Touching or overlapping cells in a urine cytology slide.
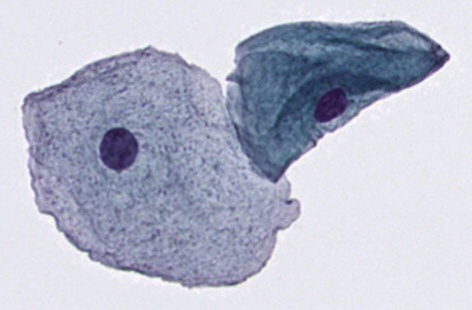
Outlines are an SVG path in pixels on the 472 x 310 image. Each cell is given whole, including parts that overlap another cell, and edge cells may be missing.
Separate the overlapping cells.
Cells identified: 2 superficial squamous cells.
1. Superficial squamous cell: d="M448 53L430 37L402 21H298L277 25L254 34L237 45L234 51L236 65L226 79V103L235 119L242 149L256 171L267 179H279L290 164L313 149L322 137L344 127L369 104L420 83L448 61Z"
2. Superficial squamous cell: d="M24 98L22 125L29 143L28 168L39 211L52 216L59 231L75 247L95 262L110 269L134 271L185 287H231L244 282L263 268L276 247L279 231L291 226L302 213V207L293 197L292 187L284 177V170L243 131L227 105L219 81L206 69L184 61L177 53L154 47L118 53L82 67L63 83L38 90Z"